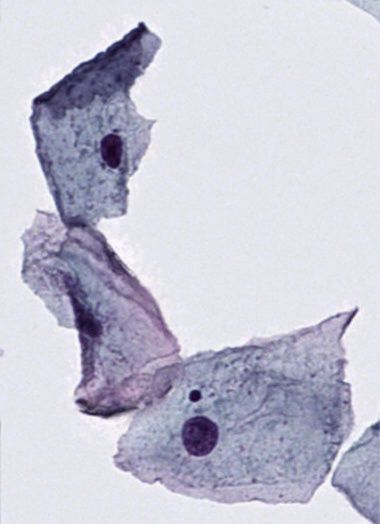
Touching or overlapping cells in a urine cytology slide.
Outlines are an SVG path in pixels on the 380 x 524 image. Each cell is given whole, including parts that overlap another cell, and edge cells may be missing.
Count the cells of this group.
In this view: 3 superficial squamous cells.
Superficial squamous cell at d="M142 24L102 54L80 64L54 88L40 94L32 104L30 125L36 142L38 162L42 166L62 222L69 230L85 232L106 218H119L128 211V180L146 154L152 136V122L139 115L130 97V90L146 72L160 46L158 36Z"
Superficial squamous cell at d="M40 211L34 216L33 224L24 232L22 239V277L38 294L56 322L75 329L80 337L82 378L74 392L76 406L91 416L122 418L163 400L180 385L184 377V364L180 356V344L164 321L157 301L100 234L91 215L78 214L65 218L59 217L52 210Z"
Superficial squamous cell at d="M358 310L354 308L306 330L267 339L254 338L220 350L207 348L176 364L161 365L147 399L138 407L114 449L115 464L122 472L130 474L131 478L148 488H154L155 483L160 481L164 487L185 497L246 501L258 505L307 504L324 485L339 449L355 429L353 388L344 382L348 357L343 347V335Z"